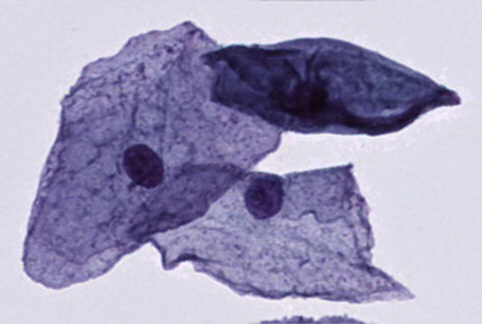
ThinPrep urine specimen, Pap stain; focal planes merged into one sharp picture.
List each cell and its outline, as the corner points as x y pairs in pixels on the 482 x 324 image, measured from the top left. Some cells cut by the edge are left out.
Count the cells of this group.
3 superficial squamous cells.
1. Superficial squamous epithelial cell: [207 56 213 73 211 94 217 102 288 132 363 136 393 134 423 114 436 108 453 107 461 102 453 91 427 76 343 40 303 38 270 46 231 46 217 48]
2. Superficial squamous epithelial cell: [193 23 183 22 168 30 133 36 119 53 109 58 99 58 82 69 72 89 61 99 61 120 57 138 39 179 39 189 33 202 23 247 23 269 37 284 48 288 66 288 100 276 124 254 146 244 157 233 177 228 202 215 244 173 278 148 281 131 269 118 264 92]
3. Superficial squamous epithelial cell: [139 223 141 232 159 251 161 264 165 269 175 270 187 262 198 272 215 278 241 296 258 296 267 300 295 296 355 304 407 302 413 298 409 288 380 270 371 261 375 238 369 222 369 204 359 191 355 173 349 166 301 170 281 176 270 172 245 172 227 162 197 162 171 172 164 183 151 192]